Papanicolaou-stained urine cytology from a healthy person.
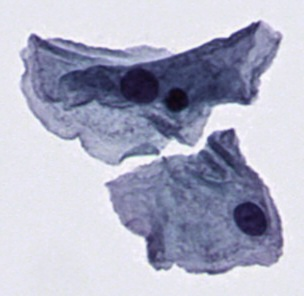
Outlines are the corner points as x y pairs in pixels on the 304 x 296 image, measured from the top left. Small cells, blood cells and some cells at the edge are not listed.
1. Superficial squamous cell: [282 37 278 31 259 20 228 38 210 40 194 50 156 62 144 72 131 73 129 82 133 92 143 81 151 89 148 100 134 98 133 102 154 109 158 130 182 146 194 146 202 138 208 114 215 105 256 102 262 75 272 64]
2. Superficial squamous cell: [28 38 22 51 24 72 20 87 32 114 52 134 66 140 77 139 89 155 110 166 118 166 122 160 133 156 156 156 166 148 169 140 179 141 186 146 198 142 204 122 197 132 184 139 173 115 174 107 186 96 196 78 194 66 184 56 170 56 166 50 156 46 105 50 62 38 40 38 36 34]
3. Superficial squamous cell: [234 130 214 132 208 140 208 146 196 154 167 156 108 182 110 200 119 220 130 231 146 240 146 257 154 269 168 270 172 266 179 266 190 274 223 274 238 266 271 266 279 260 284 250 280 213 268 186 240 154]
Cells identified: 3 superficial squamous cells.